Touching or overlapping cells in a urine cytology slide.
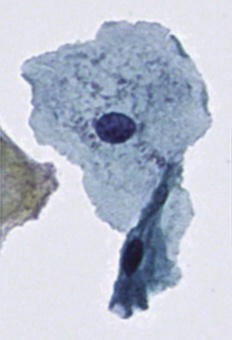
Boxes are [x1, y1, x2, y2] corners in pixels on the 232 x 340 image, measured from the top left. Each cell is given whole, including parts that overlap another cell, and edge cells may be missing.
Superficial squamous epithelial cell at [22, 22, 212, 232]
Superficial squamous epithelial cell at [108, 169, 194, 320]
In this view: 2 superficial squamous cells.